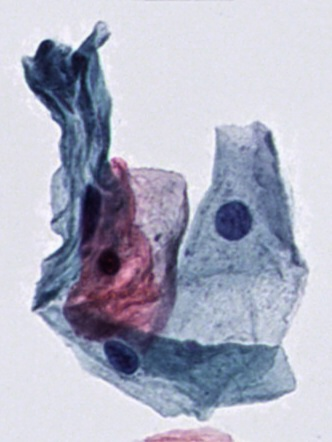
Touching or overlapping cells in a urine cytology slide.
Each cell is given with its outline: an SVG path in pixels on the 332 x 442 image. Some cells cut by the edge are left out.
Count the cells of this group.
Cells identified: 4 superficial squamous cells.
Superficial squamous cell at d="M103 22L93 25L78 49L71 43L49 38L40 43L32 55H23L25 85L61 127L60 167L51 181L49 202L53 212L51 228L63 237V244L54 256L43 262L42 279L37 283L32 303L35 313L67 298L93 300L102 289L113 285L118 276L115 250L127 231L131 202L109 159L113 101L108 93L97 47L101 41L111 36V31Z"
Superficial squamous cell at d="M112 158L101 167L92 182L102 200L101 220L93 240L81 249L82 277L69 291L64 314L80 338L96 344L120 338L144 356L178 301L179 258L191 219V207L185 181L178 173L151 166L127 167Z"
Superficial squamous cell at d="M262 121H252L246 127L216 126L212 176L206 195L193 220L184 258L163 289L156 323L142 345L145 372L152 378L172 382L177 390L191 397L196 403L199 419L202 421L225 403L238 405L245 402L273 369L279 342L298 309L308 280L307 263L297 251L295 243L293 186L281 175L273 133Z"
Superficial squamous cell at d="M37 311L49 329L59 335L74 352L83 369L100 382L130 396L140 405L163 417L193 415L202 424L213 415L215 408L269 401L291 393L296 383L283 345L270 347L267 344L227 343L205 347L195 339L180 341L153 335L114 320L106 303L100 299L73 306L49 305Z"